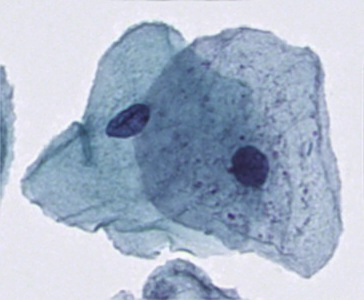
Touching or overlapping cells in a urine cytology slide.
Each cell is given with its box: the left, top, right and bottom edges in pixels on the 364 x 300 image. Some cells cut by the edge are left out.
- left=134, top=26, right=345, bottom=279: superficial squamous epithelial cell
- left=20, top=21, right=266, bottom=259: superficial squamous epithelial cell
In this view: 2 superficial squamous cells.